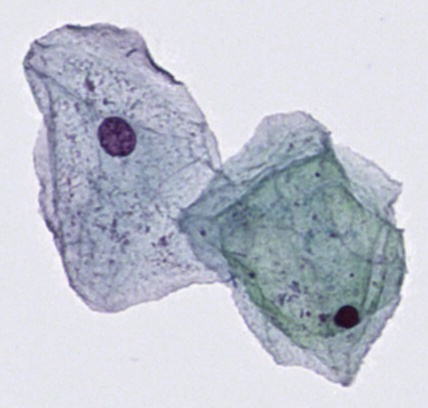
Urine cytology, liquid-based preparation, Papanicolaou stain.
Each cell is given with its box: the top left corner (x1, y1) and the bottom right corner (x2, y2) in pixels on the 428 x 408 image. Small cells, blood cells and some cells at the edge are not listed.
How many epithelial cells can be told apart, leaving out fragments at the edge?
2 superficial squamous cells.
Superficial squamous cells: x1=24, y1=24, x2=252, y2=314; x1=179, y1=112, x2=407, y2=386